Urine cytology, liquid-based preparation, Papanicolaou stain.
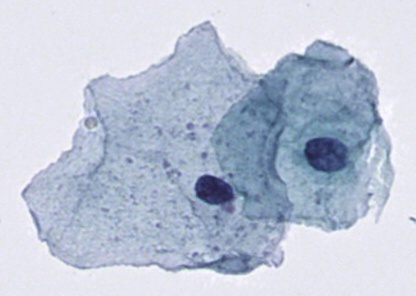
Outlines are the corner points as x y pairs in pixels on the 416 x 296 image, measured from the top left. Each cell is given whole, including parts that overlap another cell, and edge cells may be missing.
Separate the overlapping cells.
2 superficial squamous cells.
1. Superficial squamous epithelial cell: [320 40 304 54 286 55 227 109 212 133 212 158 215 169 233 189 247 216 263 222 298 224 337 232 354 225 371 212 380 211 385 204 394 180 390 163 392 144 382 126 378 110 378 82 371 70 340 46]
2. Superficial squamous epithelial cell: [280 78 272 72 266 76 256 74 240 55 222 44 212 23 202 22 182 35 172 56 160 64 129 78 115 78 106 74 92 80 84 90 86 115 74 132 72 146 54 163 38 172 22 190 22 197 30 208 38 236 47 243 52 255 58 260 82 270 117 264 155 264 170 272 210 270 220 274 248 274 259 266 280 265 284 262 283 238 288 224 294 219 293 199 278 167 280 135 284 122 284 88]